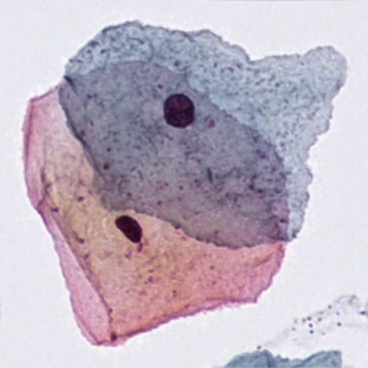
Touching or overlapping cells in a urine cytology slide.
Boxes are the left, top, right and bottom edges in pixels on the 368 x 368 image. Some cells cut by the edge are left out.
1. Superficial squamous epithelial cell: left=56, top=22, right=348, bottom=248
2. Superficial squamous epithelial cell: left=22, top=58, right=294, bottom=348
Cells identified: 2 superficial squamous cells.